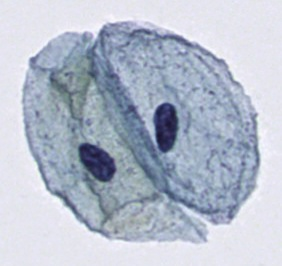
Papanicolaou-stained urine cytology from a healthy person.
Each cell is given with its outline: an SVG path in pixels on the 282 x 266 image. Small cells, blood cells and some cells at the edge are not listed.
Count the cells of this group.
Cells identified: 2 superficial squamous cells.
Superficial squamous cell at d="M103 26L89 52V69L99 93L101 107L119 133L127 151L156 188L169 199L213 225L229 223L257 187L261 163L257 113L246 91L232 77L225 61L173 31L152 23L117 21Z"
Superficial squamous cell at d="M55 38L32 57L27 65L23 86L25 136L31 155L39 166L43 183L50 194L61 199L85 226L111 239L187 241L203 245L207 239L206 225L172 194L167 163L152 141L128 90L101 52L93 35L73 31Z"